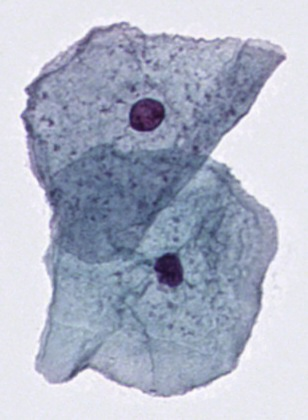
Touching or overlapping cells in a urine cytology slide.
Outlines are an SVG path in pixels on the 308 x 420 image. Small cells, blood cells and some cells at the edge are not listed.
Superficial squamous epithelial cell at d="M280 47L260 38L204 40L178 34H145L136 26L120 22L91 29L82 39L46 64L26 88L28 102L20 118L26 130L30 169L46 191V198L52 206L53 233L91 260H109L135 253L156 215L176 198L202 168L224 134L248 114L265 82L285 58Z"
Superficial squamous epithelial cell at d="M100 144L71 161L46 189L52 208L51 240L42 261L52 280V300L48 306L34 368L52 384L67 382L84 369L93 368L116 384L138 388L151 396H181L211 383L238 366L241 352L260 314L264 276L278 250V227L269 211L244 190L230 168L218 160L204 158L186 150L129 149Z"
2 superficial squamous cells.